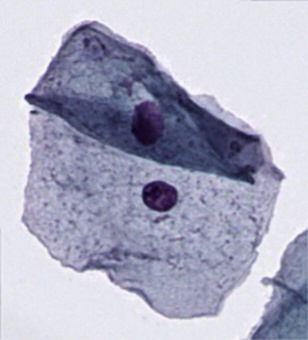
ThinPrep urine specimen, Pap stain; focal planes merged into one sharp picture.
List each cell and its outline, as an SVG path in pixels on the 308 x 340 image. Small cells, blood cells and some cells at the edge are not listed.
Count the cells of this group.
Cells identified: 2 superficial squamous cells.
Superficial squamous epithelial cell at d="M26 96V100L55 114L77 133L152 164L166 165L218 180L239 181L250 186L256 184L254 177L264 167L259 134L234 128L197 105L165 73L143 45L123 40L117 30L95 20L79 23L66 32L59 51Z"
Superficial squamous epithelial cell at d="M52 88L44 98L34 103L30 117L31 176L21 216L26 218L25 226L29 235L49 257L56 258L60 264L76 271L103 269L110 283L149 302L165 315L183 319L221 315L227 300L245 285L249 274L260 262L259 245L270 232L283 171L275 165L265 136L225 111L212 97L206 95L94 99L79 96L66 88Z"